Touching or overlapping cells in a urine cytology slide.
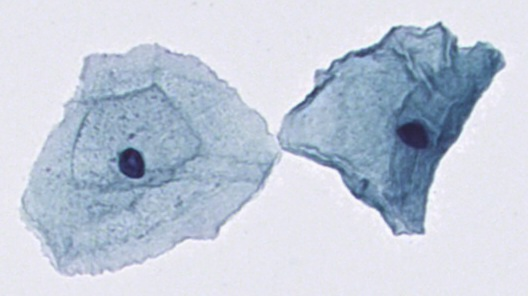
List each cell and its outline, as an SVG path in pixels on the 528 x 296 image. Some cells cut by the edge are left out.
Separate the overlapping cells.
2 superficial squamous cells.
1. Superficial squamous epithelial cell: d="M444 24L428 28L398 26L378 44L350 52L327 68L318 70L314 76L312 94L284 116L278 130V142L286 152L336 169L354 196L366 205L376 208L395 234L420 236L426 232V200L438 162L462 132L479 98L505 66L504 56L484 42L470 48L459 47L453 33Z"
2. Superficial squamous epithelial cell: d="M263 117L245 105L240 94L194 56L174 54L156 44H141L125 54L88 55L82 62L78 89L64 108L62 122L51 132L33 166L28 188L22 196L20 216L31 233L39 238L55 269L68 276L116 272L160 256L183 240H212L224 223L258 194L281 158L282 152Z"